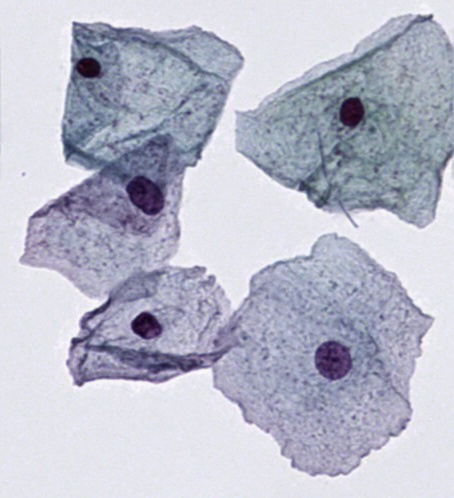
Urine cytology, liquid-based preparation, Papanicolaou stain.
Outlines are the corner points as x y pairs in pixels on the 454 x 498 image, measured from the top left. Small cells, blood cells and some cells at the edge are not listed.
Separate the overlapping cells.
In this view: 5 superficial squamous cells.
1. Superficial squamous cell: [75 23 71 30 71 69 61 124 61 142 66 161 71 167 97 171 99 176 122 190 135 203 151 205 171 201 181 191 183 171 198 161 220 121 231 84 243 67 243 55 231 43 194 25 175 31 146 31 135 27 120 29 107 23]
2. Superficial squamous cell: [235 117 237 151 281 185 303 191 310 202 323 212 354 215 378 210 391 211 406 223 423 229 433 222 437 214 441 176 453 159 453 45 431 16 397 15 367 39 359 41 350 54 318 64 299 78 279 87 275 93 264 98 255 110 243 111]
3. Superficial squamous cell: [175 142 164 133 148 135 99 172 45 203 29 217 21 263 59 272 87 297 97 301 137 305 148 300 155 293 159 281 169 268 169 261 179 248 181 240 179 210 183 200 183 173 187 163]
4. Superficial squamous cell: [218 280 205 267 199 265 159 265 132 273 118 282 102 305 90 310 79 320 79 333 69 345 67 365 76 384 84 385 96 379 165 383 176 375 213 365 235 338 229 298]
5. Superficial squamous cell: [329 233 317 239 308 255 277 261 257 271 249 282 249 293 240 307 209 335 205 354 212 365 211 375 215 388 239 405 247 423 256 425 274 437 283 456 294 468 309 475 341 477 354 472 366 455 381 448 391 437 403 433 413 415 409 383 421 356 421 339 431 329 433 316 420 310 399 279 373 261 359 245 347 237]